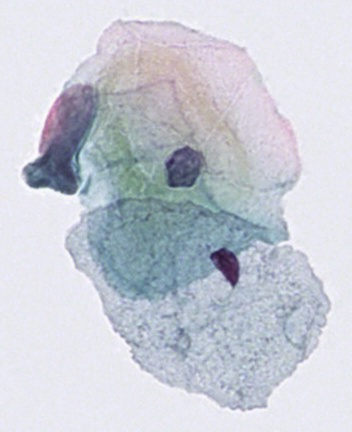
Papanicolaou-stained urine cytology from a healthy person.
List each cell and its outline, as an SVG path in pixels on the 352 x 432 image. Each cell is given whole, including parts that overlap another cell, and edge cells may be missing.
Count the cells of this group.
2 superficial squamous cells.
Superficial squamous epithelial cell at d="M120 20L110 24L103 32L95 54L75 71L49 110L40 138V156L24 168L22 178L36 188L45 186L63 194L77 195L86 209V221L96 255L110 282L135 296L160 298L182 284L200 279L214 268H222V252L224 250L238 252L257 242L281 244L289 239L282 200L300 180L302 165L292 126L270 98L259 70L244 48L176 22Z"
Superficial squamous epithelial cell at d="M85 213L68 232L64 244L73 256L77 269L95 284L110 324L127 342L135 362L142 370L166 386L181 388L193 394H205L232 410H260L267 405L273 389L285 381L317 346L328 318L330 302L322 288V282L312 272L304 254L290 244L268 240L258 226L235 214L216 212L192 202H174L154 196L118 198Z"